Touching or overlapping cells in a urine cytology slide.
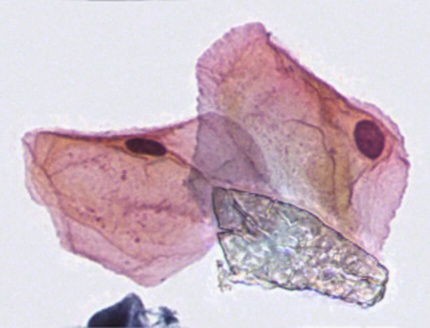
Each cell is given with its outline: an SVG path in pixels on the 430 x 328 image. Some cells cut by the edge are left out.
1. Superficial squamous cell: d="M231 28L199 56L195 66L199 112L195 119L196 174L210 186L214 197L227 195L243 204L278 205L291 222L310 232L322 245L335 248L347 244L369 256H377L391 232V222L399 210L409 182L411 161L402 132L395 122L373 103L343 95L307 70L269 34L261 22H249Z"
2. Superficial squamous cell: d="M265 158L245 128L216 112H201L199 116L181 122L131 128L120 132H79L43 128L29 131L21 140L25 160V186L35 202L45 206L51 214L61 246L71 254L91 260L109 272L128 277L143 288L159 286L175 272L206 255L217 244L222 231L238 223L245 202L273 196Z"
3. Superficial squamous cell: d="M210 186L215 230L224 261L234 280L264 289L311 294L370 309L383 299L389 285L388 264L375 249L358 236L287 199L228 186Z"
3 superficial squamous cells.